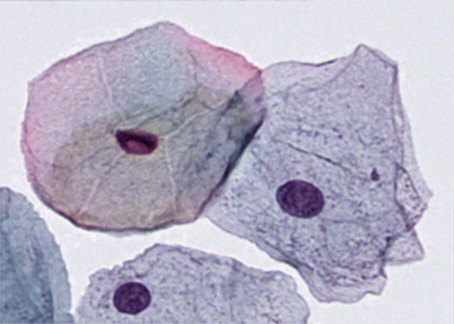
Touching or overlapping cells in a urine cytology slide.
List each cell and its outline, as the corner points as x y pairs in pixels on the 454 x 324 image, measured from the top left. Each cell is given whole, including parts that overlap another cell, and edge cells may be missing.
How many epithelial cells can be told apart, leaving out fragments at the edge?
3 superficial squamous cells.
Superficial squamous cell at [260 69 239 53 191 36 181 26 171 22 151 24 119 40 89 46 55 62 30 82 29 98 21 127 21 150 33 192 48 209 67 218 77 228 113 236 145 234 175 224 194 222 202 216 217 190 241 160 267 116 265 86]
Superficial squamous cell at [363 44 347 57 320 64 278 62 265 68 260 75 240 87 222 107 197 119 176 133 169 142 180 220 191 222 198 216 205 216 233 236 257 244 273 259 298 271 308 284 311 294 320 302 354 304 365 296 376 296 385 290 386 269 418 262 425 255 415 228 431 201 431 189 421 176 415 157 411 128 399 93 399 70 390 57]
Superficial squamous cell at [75 312 75 320 82 324 305 324 311 314 308 303 297 292 294 280 288 274 278 270 257 270 235 258 161 242 116 268 97 270 91 277]